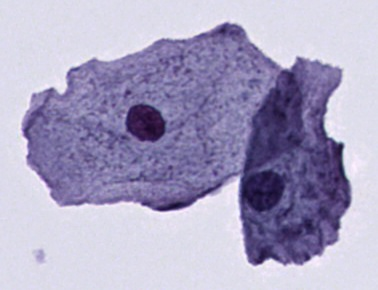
Urine cytology, liquid-based preparation, Papanicolaou stain.
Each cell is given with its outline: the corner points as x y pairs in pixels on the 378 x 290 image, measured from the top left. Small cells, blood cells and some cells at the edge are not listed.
1. Superficial squamous epithelial cell: [303 85 294 72 279 67 273 59 258 50 244 29 235 23 222 23 211 31 189 39 159 39 139 53 121 57 117 61 91 59 76 66 67 73 67 89 64 93 46 89 35 94 21 125 27 139 25 159 29 169 43 179 57 204 67 207 86 203 139 203 155 211 178 211 209 193 217 192 249 167 263 165 297 141 303 127]
2. Superficial squamous epithelial cell: [331 65 308 59 296 62 284 73 253 121 247 144 247 165 241 175 238 189 245 255 253 265 261 265 269 259 288 265 305 265 339 239 339 223 351 205 351 184 343 168 343 146 339 141 329 138 325 131 327 101 331 91 341 81 340 70]
2 superficial squamous cells.